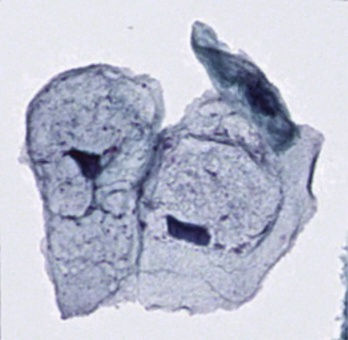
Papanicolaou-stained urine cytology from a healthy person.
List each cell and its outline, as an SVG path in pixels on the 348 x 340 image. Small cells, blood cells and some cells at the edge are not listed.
- d="M195 22L192 28L193 51L210 80L219 89L226 107L247 123L272 153L282 154L288 151L297 139L298 131L282 94L269 84L243 51L229 49L221 41L215 28L200 21Z": superficial squamous epithelial cell
- d="M112 64H91L56 74L40 88L26 108V140L18 157L35 176L42 197L44 237L40 248L46 272L54 286L58 310L64 318L86 316L104 306L136 298L138 262L142 248L140 208L158 178L170 145L167 130L162 127L166 105L159 81L148 74H136L128 68Z": superficial squamous epithelial cell
- d="M321 132L307 126H297L279 112L256 107L233 93H215L209 89L194 101L184 113L181 122L155 141L138 186L135 298L142 309L147 312L183 315L205 314L213 310L232 311L258 295L268 274L290 252L300 230L317 209L318 202L314 199L312 186L323 144Z": superficial squamous epithelial cell
Cells identified: 3 superficial squamous cells.